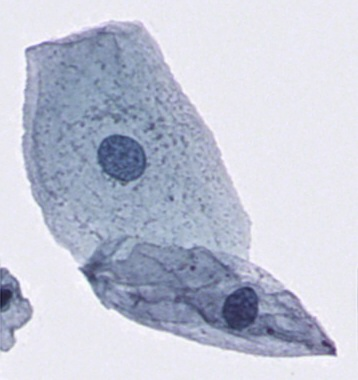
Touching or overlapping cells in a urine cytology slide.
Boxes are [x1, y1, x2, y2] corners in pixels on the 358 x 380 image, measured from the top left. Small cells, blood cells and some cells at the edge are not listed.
- [21, 20, 251, 282]: superficial squamous epithelial cell
- [85, 242, 335, 358]: superficial squamous epithelial cell
In this view: 2 superficial squamous cells.